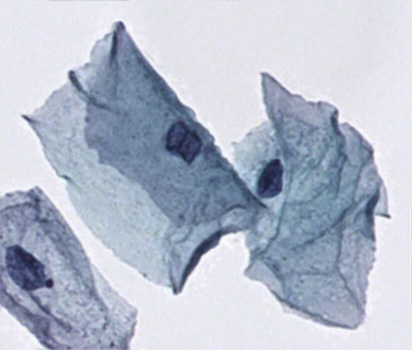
ThinPrep urine specimen, Pap stain; focal planes merged into one sharp picture.
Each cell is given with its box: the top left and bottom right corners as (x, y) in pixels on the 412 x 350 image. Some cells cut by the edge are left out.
Superficial squamous cells: (26, 21), (264, 295); (218, 73), (388, 331); (0, 187), (138, 349)
3 superficial squamous cells.